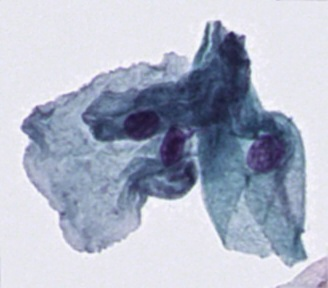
Urine cytology, liquid-based preparation, Papanicolaou stain.
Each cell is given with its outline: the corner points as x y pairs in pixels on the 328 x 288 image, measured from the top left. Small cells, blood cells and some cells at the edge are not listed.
1. Superficial squamous epithelial cell: [247 41 231 25 217 18 211 19 205 25 194 69 179 81 153 87 143 87 140 83 123 83 83 104 81 116 90 139 105 148 124 148 155 142 172 135 212 133 238 125 250 112 254 89 253 65]
2. Superficial squamous epithelial cell: [181 56 171 54 158 64 142 62 130 68 103 72 85 87 38 105 23 122 22 131 30 138 22 158 24 169 42 196 57 211 64 238 74 249 91 254 118 243 139 226 142 221 143 204 148 197 175 200 186 196 196 185 200 170 193 155 194 133 198 128 194 122 194 101 202 83 189 72 187 60]
3. Superficial squamous epithelial cell: [247 96 229 116 209 120 196 130 204 204 228 250 246 252 260 258 273 255 280 258 286 266 297 268 306 262 306 252 302 246 302 234 306 226 304 142 296 124 286 114 265 110 255 96]
3 superficial squamous cells.